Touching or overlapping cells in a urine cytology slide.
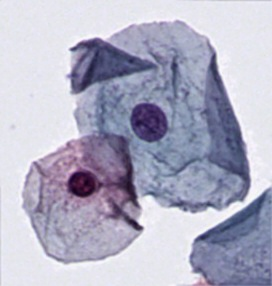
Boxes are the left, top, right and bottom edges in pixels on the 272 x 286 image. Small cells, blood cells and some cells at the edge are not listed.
- left=70, top=21, right=250, bottom=213: superficial squamous cell
- left=22, top=133, right=144, bottom=263: superficial squamous cell
In this view: 2 superficial squamous cells.